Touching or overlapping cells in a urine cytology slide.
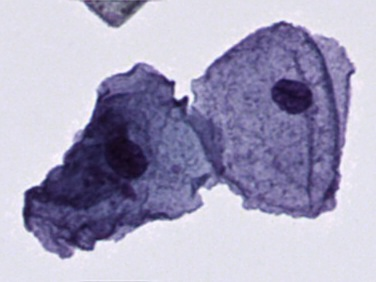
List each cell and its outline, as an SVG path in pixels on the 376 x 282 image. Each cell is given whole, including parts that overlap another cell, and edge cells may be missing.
- d="M281 21L258 29L213 62L204 75L192 82L194 102L188 115L217 175L238 195L246 208L273 215L311 219L333 210L336 205V193L342 180L340 161L350 112V80L356 67L342 45L334 38L312 35L308 29Z": superficial squamous epithelial cell
- d="M152 65L138 63L128 73L114 75L102 81L98 87V99L91 121L77 136L74 145L65 152L62 163L51 170L40 185L28 189L24 194V227L36 235L50 252L70 257L74 251H90L99 241L121 239L132 229L150 221L178 219L201 208L200 189L202 187L216 185L222 181L224 137L220 127L187 101L178 98L171 81L159 74Z": superficial squamous epithelial cell
Cells identified: 2 superficial squamous cells.